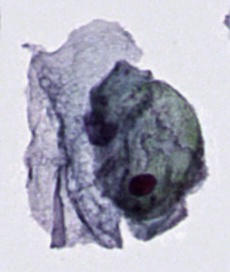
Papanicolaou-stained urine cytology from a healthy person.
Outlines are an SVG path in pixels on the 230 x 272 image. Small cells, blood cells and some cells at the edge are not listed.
1. Superficial squamous cell: d="M94 20L80 26L69 34L57 52L37 51L29 65L27 122L31 142L23 156L27 174L25 188L32 217L49 233L51 244L57 250L96 242L107 250H119L123 244L119 216L127 201L129 181L135 169V152L129 137L133 128L149 114L151 94L157 80L151 71L139 65L143 52L132 35L121 24Z"
2. Superficial squamous cell: d="M122 65L97 84L90 94L85 131L97 155L95 185L100 194L124 217L133 237L141 242H149L176 227L186 218L187 196L205 184L209 174L205 162V141L196 112L176 89L156 79L144 68Z"
In this view: 2 superficial squamous cells.